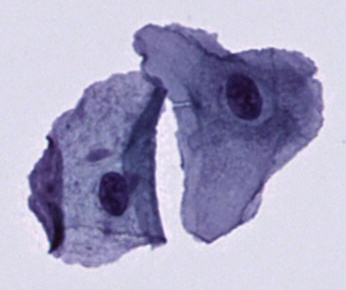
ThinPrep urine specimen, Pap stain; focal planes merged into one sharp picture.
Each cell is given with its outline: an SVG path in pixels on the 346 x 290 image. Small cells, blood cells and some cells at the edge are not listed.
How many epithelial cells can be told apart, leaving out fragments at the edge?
In this view: 2 superficial squamous cells.
1. Superficial squamous cell: d="M147 25L135 34L133 50L141 61L142 72L169 96L173 105V114L177 121V142L185 173V191L179 212L181 223L190 236L203 243H211L254 218L261 208L263 188L268 179L309 145L321 131L323 87L315 76L316 65L299 51L267 47L231 53L221 46L211 32L183 27L176 23L162 27Z"
2. Superficial squamous cell: d="M142 71L118 73L87 87L77 107L55 119L47 137V147L27 177L31 187L27 205L45 230L49 253L71 265L102 267L115 262L136 247L145 245L157 249L165 244V232L157 202V125L165 109L167 90L159 79Z"